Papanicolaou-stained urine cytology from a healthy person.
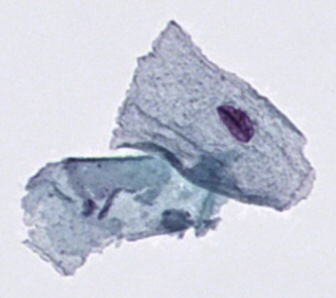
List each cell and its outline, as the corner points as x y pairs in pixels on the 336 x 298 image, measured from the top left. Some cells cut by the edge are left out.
Superficial squamous epithelial cell at [168 23 154 40 149 53 140 58 136 65 134 79 116 115 112 145 160 155 171 162 172 167 189 182 236 202 286 211 307 198 316 181 316 174 310 161 304 157 305 135 264 95 232 73 208 61 181 26 174 21]
Superficial squamous epithelial cell at [231 165 224 155 216 154 204 155 192 161 165 153 143 153 129 157 70 157 42 167 26 185 22 197 26 245 52 263 60 275 72 275 92 254 118 241 136 241 153 235 180 235 187 230 192 230 198 237 206 236 212 229 220 227 218 213 225 202 232 198 234 176]
Cells identified: 2 superficial squamous cells.